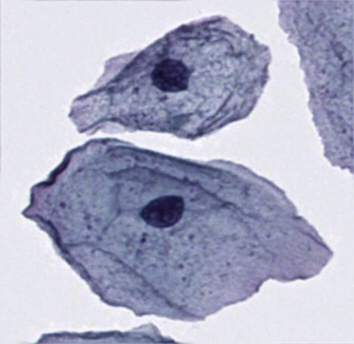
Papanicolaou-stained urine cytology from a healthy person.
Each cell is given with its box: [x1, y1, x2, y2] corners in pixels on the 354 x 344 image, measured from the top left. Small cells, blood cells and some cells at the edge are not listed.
Superficial squamous cells: [69, 16, 271, 140]; [23, 137, 333, 322]
In this view: 2 superficial squamous cells.